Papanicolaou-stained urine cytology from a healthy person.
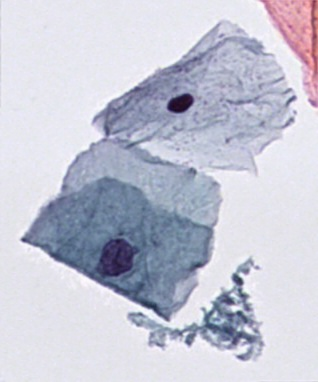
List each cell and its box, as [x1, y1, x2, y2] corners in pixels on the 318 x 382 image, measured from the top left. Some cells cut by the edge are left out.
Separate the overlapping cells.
Cells identified: 2 superficial squamous cells.
1. Superficial squamous cell: [93, 21, 297, 171]
2. Superficial squamous cell: [23, 139, 221, 321]